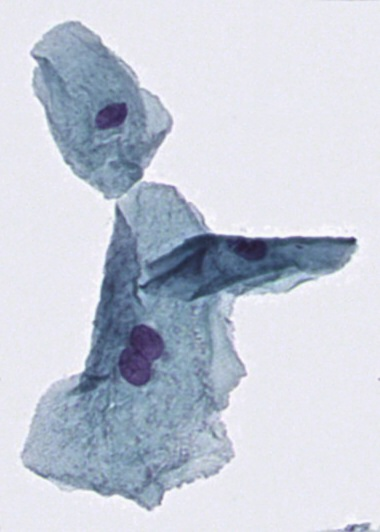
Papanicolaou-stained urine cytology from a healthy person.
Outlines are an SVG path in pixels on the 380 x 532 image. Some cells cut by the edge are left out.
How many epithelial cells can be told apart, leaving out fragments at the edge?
Cells identified: 3 superficial squamous cells.
- d="M65 22L46 33L31 49L30 55L36 62L32 74V88L44 107L56 146L72 172L96 188L102 196L116 200L141 179L156 150L170 134L172 118L155 95L139 86L138 78L131 67L112 54L93 31L79 22Z": superficial squamous epithelial cell
- d="M141 291L157 298L176 297L208 311H235L240 307L232 301L282 298L304 286L323 282L330 275L343 271L357 254L360 243L358 239L324 244L318 240L200 236L155 256L144 268Z": superficial squamous epithelial cell
- d="M140 182L114 206L112 240L106 256L100 302L94 317L85 370L82 374L54 382L38 400L26 444L22 449V462L29 470L61 490H90L102 496L116 494L130 499L144 510H156L168 491L217 474L234 458L233 446L220 414L228 407L230 395L245 376L246 366L232 342V303L226 290L231 269L220 254L217 237L208 233L204 218L197 207L191 205L174 187L157 182Z": superficial squamous epithelial cell